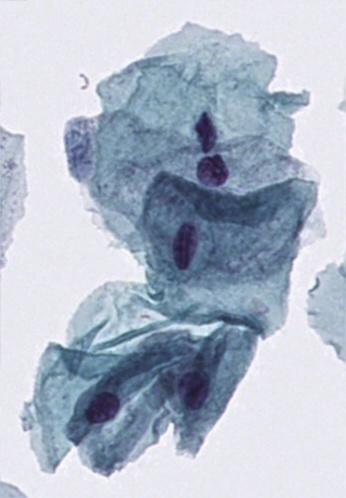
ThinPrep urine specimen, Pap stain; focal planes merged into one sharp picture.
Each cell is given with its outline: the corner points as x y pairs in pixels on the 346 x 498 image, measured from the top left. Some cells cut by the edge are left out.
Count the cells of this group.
5 superficial squamous cells.
Superficial squamous cell at [94 84 93 92 102 105 102 118 90 175 91 185 97 199 120 214 141 219 148 217 156 209 194 203 202 219 256 227 272 221 288 203 294 187 303 181 302 166 290 155 294 132 293 120 290 117 293 112 307 106 310 95 302 90 270 94 269 82 274 65 270 60 269 50 262 45 248 44 240 33 217 35 197 25 185 25 177 37 156 43 141 59 121 64]
Superficial squamous cell at [65 125 68 174 79 185 87 214 115 246 132 252 155 281 177 285 261 284 287 266 305 245 328 232 328 223 321 204 321 174 313 167 305 165 293 153 291 155 267 141 247 138 208 146 197 145 178 134 154 129 136 113 129 111 96 118 73 117]
Superficial squamous cell at [158 173 146 190 144 210 137 226 145 244 147 272 150 275 148 292 136 296 153 310 166 313 179 324 246 325 268 340 291 318 289 300 292 294 293 262 300 248 300 227 316 206 318 188 307 180 297 178 248 192 224 192 180 180 166 172]
Superficial squamous cell at [253 328 224 323 203 337 193 352 174 362 168 369 166 377 169 388 169 413 175 427 176 449 181 457 191 459 197 455 205 437 226 411 233 393 248 372 259 339]
Superficial squamous cell at [219 342 192 334 188 329 166 335 139 347 112 374 87 393 79 403 75 419 67 428 69 439 83 452 86 467 102 478 111 478 125 467 137 463 147 449 158 445 173 422 204 404 216 389 222 366]